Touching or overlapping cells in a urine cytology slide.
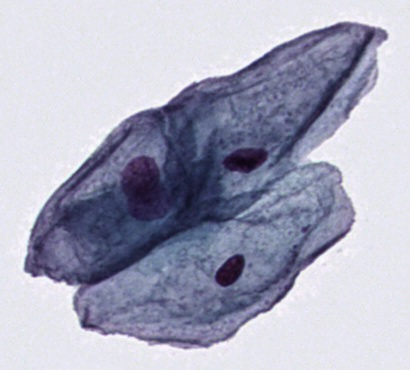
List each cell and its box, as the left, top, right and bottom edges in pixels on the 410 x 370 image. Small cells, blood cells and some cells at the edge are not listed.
Superficial squamous cells: left=163, top=23, right=387, bottom=227; left=23, top=105, right=215, bottom=285; left=73, top=163, right=355, bottom=349
3 superficial squamous cells.